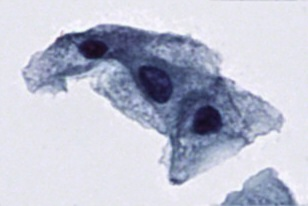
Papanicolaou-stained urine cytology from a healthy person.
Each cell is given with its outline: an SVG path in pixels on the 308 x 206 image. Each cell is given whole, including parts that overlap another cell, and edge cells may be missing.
- d="M160 33L118 24H101L82 32H68L55 39L45 51L32 53L22 73L32 94L58 97L61 93L68 92L69 78L81 81L102 74L114 64L130 63Z": superficial squamous epithelial cell
- d="M164 32L148 36L112 52L94 72L90 88L144 130H155L162 138L172 140L182 135L199 105L220 95L223 86L220 68L222 54L188 34Z": superficial squamous epithelial cell
- d="M86 51L89 58L117 59L125 64L145 98L162 115L169 128L168 145L162 158L164 166L172 172L170 181L173 186L185 184L233 159L258 136L268 135L273 131L279 134L285 125L284 116L273 105L253 93L240 91L235 81L185 69L153 52L128 32L116 31L94 37Z": superficial squamous epithelial cell
In this view: 3 superficial squamous cells.